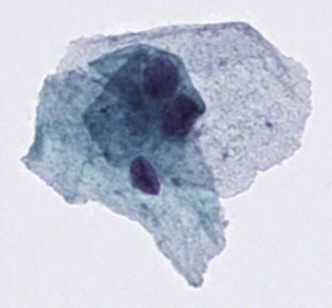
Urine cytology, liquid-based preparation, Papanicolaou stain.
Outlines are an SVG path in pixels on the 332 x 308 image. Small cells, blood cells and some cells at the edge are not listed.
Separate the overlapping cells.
Cells identified: 2 superficial squamous cells.
Superficial squamous cell at d="M107 44L96 65L98 81L87 114L98 151L118 165L138 169L160 182L204 192L213 200H228L239 196L257 177L295 155L304 144L305 119L311 110L310 73L304 66L287 58L271 38L259 33L252 24L206 20L181 22L140 30Z"
Superficial squamous cell at d="M80 38L68 46L60 68L50 74L43 84L36 109V135L22 162L28 170L50 184L66 202L84 204L95 200L142 223L150 230L158 248L171 259L176 270L190 284L200 288L209 262L226 244L224 234L228 225V218L220 203L214 172L198 139V122L206 111L203 96L193 84L184 59L175 53L147 44L142 34Z"